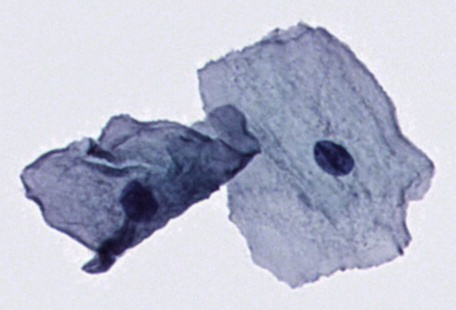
ThinPrep urine specimen, Pap stain; focal planes merged into one sharp picture.
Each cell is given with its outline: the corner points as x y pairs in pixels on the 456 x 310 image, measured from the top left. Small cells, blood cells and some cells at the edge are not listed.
1. Superficial squamous cell: [306 23 298 23 286 29 274 29 258 43 210 61 198 73 198 89 206 124 225 156 229 169 226 194 230 220 248 243 252 261 290 287 303 287 336 271 370 269 402 255 411 241 406 227 407 205 410 201 416 201 428 193 434 175 433 162 400 133 394 103 380 87 376 77 342 41 321 27 310 27]
2. Superficial squamous cell: [260 143 248 130 246 115 234 106 217 109 204 121 194 122 188 127 173 123 144 122 128 115 117 115 108 121 98 139 90 136 79 143 72 142 38 159 23 171 21 182 26 200 42 210 46 226 75 240 95 258 81 270 87 274 102 275 127 250 134 249 164 229 168 220 176 220 192 205 211 198 221 185 242 173 261 154]
Cells identified: 2 superficial squamous cells.